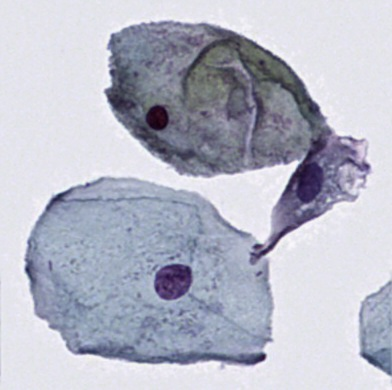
Urine cytology, liquid-based preparation, Papanicolaou stain.
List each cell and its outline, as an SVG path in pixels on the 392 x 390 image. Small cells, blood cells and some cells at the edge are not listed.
Superficial squamous cell at d="M110 38L108 71L112 83L105 96L113 115L154 157L168 163L180 174L217 177L248 169H264L294 163L308 157L315 148L332 137V131L320 107L287 62L240 34L207 23L154 21L126 27Z"
Superficial squamous cell at d="M366 140L338 137L331 131L318 135L305 160L297 165L288 179L286 189L274 207L264 251L274 249L282 237L322 218L336 205L350 203L362 195L372 171Z"
Superficial squamous cell at d="M47 205L30 233L24 268L30 280L35 314L61 335L72 353L97 355L132 363L192 365L202 361H218L228 365H260L266 361V345L272 337L274 314L270 262L254 237L228 223L206 197L196 191L156 185L132 177H100L58 194Z"
In this view: 3 superficial squamous cells.